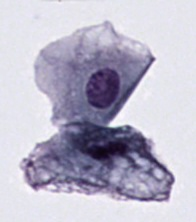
Papanicolaou-stained urine cytology from a healthy person.
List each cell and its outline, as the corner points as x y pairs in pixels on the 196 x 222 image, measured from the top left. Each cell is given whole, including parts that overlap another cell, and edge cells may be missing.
Superficial squamous cell at [110 21 78 29 50 43 40 51 34 61 34 81 52 103 52 119 55 125 74 136 86 137 96 127 112 121 154 61 147 46 119 34]
Superficial squamous cell at [22 162 22 173 26 183 38 191 106 195 119 201 165 203 171 197 174 187 174 175 157 156 151 140 126 125 66 125 49 140 38 143]
Cells identified: 2 superficial squamous cells.